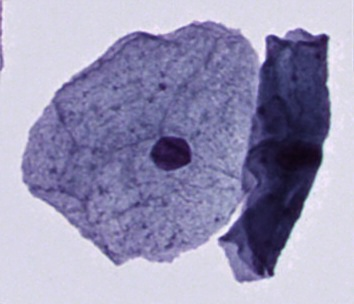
ThinPrep urine specimen, Pap stain; focal planes merged into one sharp picture.
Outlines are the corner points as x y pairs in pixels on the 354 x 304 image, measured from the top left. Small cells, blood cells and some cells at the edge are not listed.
- [322 31 289 30 281 37 271 35 265 42 261 67 256 78 247 141 249 161 259 168 268 171 291 170 311 155 318 154 326 145 323 144 332 124 332 103 327 66 328 36]: superficial squamous cell
- [240 31 216 22 193 22 161 36 149 32 133 32 119 38 103 56 76 73 59 89 31 127 21 160 21 176 29 192 62 213 114 264 124 264 138 256 151 262 167 262 177 258 181 252 197 248 208 241 228 223 245 196 259 186 258 175 249 166 249 154 257 140 261 61 257 50]: superficial squamous cell
- [320 143 296 138 270 139 254 146 245 158 242 167 244 197 234 220 221 239 228 261 242 281 254 283 272 274 276 275 275 270 282 250 304 207 325 155 325 147]: superficial squamous cell
In this view: 3 superficial squamous cells.